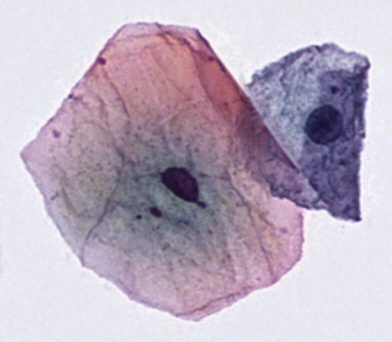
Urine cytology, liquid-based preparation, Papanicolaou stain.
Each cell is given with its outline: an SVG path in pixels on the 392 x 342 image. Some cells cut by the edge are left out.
Superficial squamous epithelial cell at d="M308 45L259 69L250 77L232 109L236 137L247 166L272 195L289 199L302 208L320 209L341 221L356 223L360 220V156L366 138L370 63L368 57L361 53L345 51L336 43Z"
Superficial squamous epithelial cell at d="M128 23L116 31L100 49L94 62L72 87L53 117L25 146L22 160L40 189L48 214L84 266L116 283L138 304L160 309L180 319L200 321L254 289L275 284L302 257V211L304 209H320L322 199L317 188L287 154L259 109L237 84L198 29L188 25Z"
Cells identified: 2 superficial squamous cells.